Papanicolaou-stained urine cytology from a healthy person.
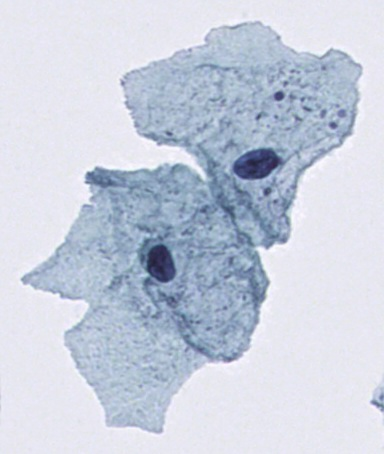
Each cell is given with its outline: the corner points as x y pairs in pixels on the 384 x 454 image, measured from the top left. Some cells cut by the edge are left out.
Superficial squamous cell at [252 21 215 27 202 46 180 50 166 59 128 71 122 79 124 103 138 135 158 145 181 147 189 152 203 171 216 206 231 223 239 239 250 246 267 249 272 245 284 244 290 238 290 210 296 197 300 175 324 155 338 149 353 132 358 112 358 81 362 68 340 49 332 49 322 55 293 51 284 45 269 27]
Superficial squamous cell at [178 163 166 163 153 169 133 171 98 167 87 172 84 179 92 190 92 195 82 205 65 241 50 257 24 277 24 283 29 287 50 291 67 299 81 299 89 303 90 307 83 319 64 335 64 342 70 349 78 370 100 399 107 423 116 429 140 427 145 431 160 433 164 427 169 403 196 369 208 361 232 363 246 353 258 324 262 302 268 292 269 279 250 230 235 202 206 183 191 167]
In this view: 2 superficial squamous cells.